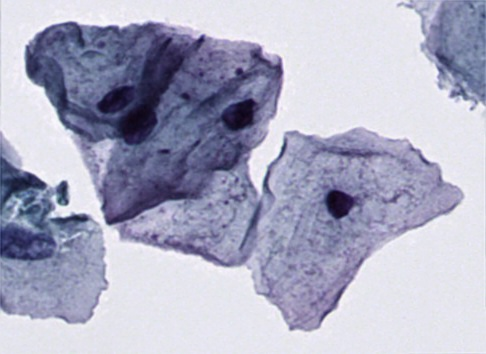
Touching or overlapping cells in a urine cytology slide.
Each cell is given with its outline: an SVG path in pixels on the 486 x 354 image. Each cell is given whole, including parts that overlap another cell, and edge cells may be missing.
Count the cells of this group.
Cells identified: 4 superficial squamous cells.
- d="M32 38L25 49L27 76L44 91L57 112L61 125L73 136L83 162L93 176L103 217L108 224L118 225L149 207L183 195L194 180L213 170L212 163L196 151L195 143L234 85L236 73L221 66L205 71L194 68L201 49V36L193 29L183 25L137 23L125 27L62 23L51 25Z": superficial squamous epithelial cell
- d="M278 55L265 52L262 46L252 41L215 39L209 35H199L188 28L172 27L147 56L137 84V97L115 125L116 142L102 171L95 178L103 219L117 230L136 224L138 235H148L158 227L157 224L144 219L146 215L169 203L201 198L211 191L220 175L243 168L252 151L267 137L269 123L275 115L283 83V61Z": superficial squamous epithelial cell
- d="M404 139H383L361 127L327 139L296 131L284 134L283 150L269 165L264 178L255 217L247 233L245 258L256 291L280 309L288 328L295 331L317 329L334 310L359 268L377 249L401 233L421 227L461 203L462 191L444 182L438 165L427 160Z": superficial squamous epithelial cell
- d="M251 155L243 168L220 175L205 196L193 201L169 203L146 215V221L157 224L158 229L145 236L138 235L136 233L137 226L133 224L117 230L118 238L153 247L183 249L231 269L242 268L246 261L247 233L255 217L260 195L254 179Z": superficial squamous epithelial cell